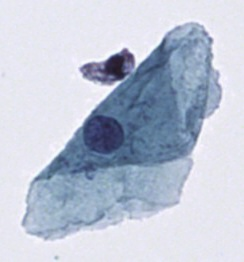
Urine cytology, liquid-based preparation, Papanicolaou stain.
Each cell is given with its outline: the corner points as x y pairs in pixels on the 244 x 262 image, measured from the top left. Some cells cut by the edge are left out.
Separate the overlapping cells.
2 superficial squamous cells.
Superficial squamous cell at [138 66 133 51 126 49 102 62 83 65 78 72 94 86 112 86 130 80 137 73]
Superficial squamous cell at [200 23 184 23 174 27 155 52 90 113 61 154 36 175 28 187 26 212 22 219 24 230 40 239 62 239 82 229 104 229 126 219 148 219 180 201 182 187 192 169 192 151 204 119 216 111 222 97 220 77 212 63 211 35]